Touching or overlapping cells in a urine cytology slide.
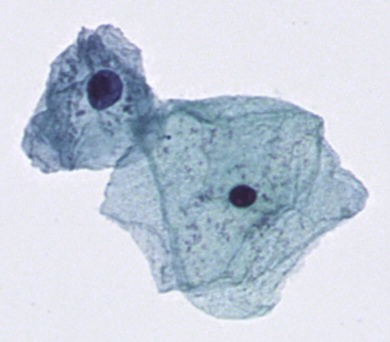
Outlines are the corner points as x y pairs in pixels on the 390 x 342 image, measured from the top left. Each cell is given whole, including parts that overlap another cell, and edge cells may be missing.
Superficial squamous epithelial cell at [115 25 81 30 72 46 57 57 49 69 45 92 27 123 21 148 31 163 45 173 118 167 136 157 151 155 163 139 165 115 161 103 146 81 143 57 138 48]
Superficial squamous epithelial cell at [162 101 140 122 137 144 112 171 99 209 104 217 126 230 145 253 155 284 161 292 179 291 199 310 220 319 258 319 274 309 281 297 285 281 301 267 303 259 319 239 364 208 367 203 367 191 355 175 339 165 336 153 325 140 325 123 317 114 280 99 250 95 223 95 199 101]
In this view: 2 superficial squamous cells.